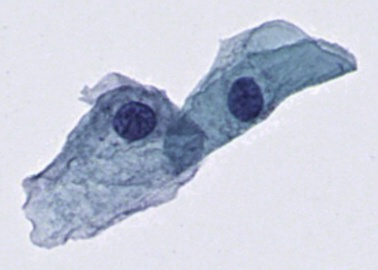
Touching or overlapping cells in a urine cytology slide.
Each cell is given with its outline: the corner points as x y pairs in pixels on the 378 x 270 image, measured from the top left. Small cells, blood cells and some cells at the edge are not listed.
1. Superficial squamous epithelial cell: [356 59 343 47 314 39 288 21 269 21 235 37 229 37 221 43 217 59 210 71 198 82 184 103 181 113 167 129 164 148 169 161 177 167 194 167 209 151 232 141 253 125 267 119 277 103 285 97 353 73 357 68]
2. Superficial squamous epithelial cell: [200 126 181 113 161 89 143 85 127 77 117 78 111 87 100 92 85 117 67 137 61 153 41 173 23 180 27 195 23 213 33 226 32 243 44 249 55 249 73 239 91 239 137 211 171 200 177 195 179 187 193 177 199 161 211 150]
Cells identified: 2 superficial squamous cells.